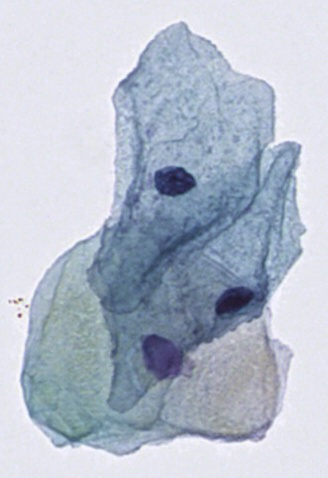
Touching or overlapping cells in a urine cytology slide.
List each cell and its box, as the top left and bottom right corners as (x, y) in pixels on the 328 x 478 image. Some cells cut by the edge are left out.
1. Superficial squamous cell: (88, 21), (274, 317)
2. Superficial squamous cell: (88, 141), (306, 367)
3. Superficial squamous cell: (20, 236), (292, 457)
In this view: 3 superficial squamous cells.